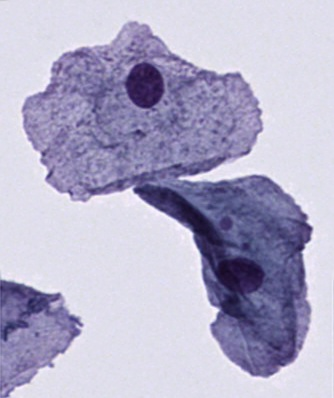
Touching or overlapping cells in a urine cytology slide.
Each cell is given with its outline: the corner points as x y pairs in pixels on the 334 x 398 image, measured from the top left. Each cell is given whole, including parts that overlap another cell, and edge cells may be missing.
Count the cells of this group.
2 superficial squamous cells.
1. Superficial squamous epithelial cell: [245 79 235 71 222 75 193 66 173 55 165 43 153 35 148 25 130 21 108 45 81 47 62 54 51 67 47 89 25 101 23 126 41 156 41 163 48 171 47 183 77 201 85 201 94 195 119 193 131 187 141 189 153 185 169 185 181 177 209 172 225 161 245 156 253 149 263 129 263 121 257 99]
2. Superficial squamous epithelial cell: [140 180 135 186 136 194 185 226 195 236 201 255 201 277 209 303 219 312 211 324 211 335 221 345 223 353 254 377 271 377 281 367 293 363 307 338 311 322 303 249 310 241 313 229 303 209 282 188 262 175 246 175 226 181 189 179 166 183 157 179]